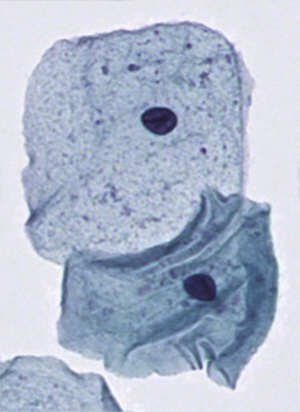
ThinPrep urine specimen, Pap stain; focal planes merged into one sharp picture.
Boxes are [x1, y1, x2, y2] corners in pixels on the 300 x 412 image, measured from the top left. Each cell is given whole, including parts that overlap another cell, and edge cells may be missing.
- [22, 22, 254, 276]: superficial squamous epithelial cell
- [56, 188, 280, 390]: superficial squamous epithelial cell
2 superficial squamous cells.